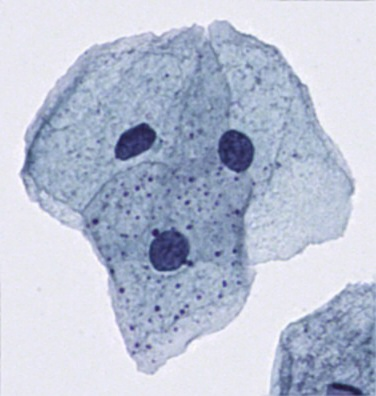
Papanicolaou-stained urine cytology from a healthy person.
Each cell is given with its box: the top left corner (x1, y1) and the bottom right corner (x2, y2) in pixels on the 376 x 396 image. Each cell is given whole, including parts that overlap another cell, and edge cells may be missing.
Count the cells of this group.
In this view: 4 superficial squamous cells.
1. Superficial squamous epithelial cell: x1=82, y1=20, x2=356, y2=266
2. Superficial squamous epithelial cell: x1=20, y1=26, x2=254, y2=264
3. Superficial squamous epithelial cell: x1=82, y1=157, x2=254, y2=374
4. Superficial squamous epithelial cell: x1=270, y1=282, x2=375, y2=395